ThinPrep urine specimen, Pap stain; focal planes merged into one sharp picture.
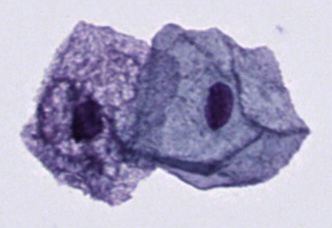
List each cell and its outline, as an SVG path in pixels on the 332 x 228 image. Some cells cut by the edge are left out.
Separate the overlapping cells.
In this view: 2 superficial squamous cells.
Superficial squamous epithelial cell at d="M155 33L140 69L136 97L130 108L126 144L131 155L149 168H161L198 190L244 188L270 179L289 162L310 134V128L292 106L290 92L283 82L273 51L266 46L242 48L218 28L184 30L176 24H168Z"
Superficial squamous epithelial cell at d="M80 22L59 46L46 68L43 82L36 92L34 116L20 131V138L60 183L82 190L100 202L119 206L131 197L141 180L158 166L164 120L178 86V65L172 55L129 34L116 32L107 26Z"